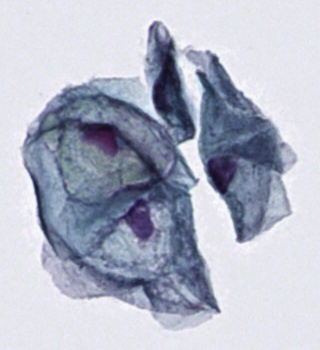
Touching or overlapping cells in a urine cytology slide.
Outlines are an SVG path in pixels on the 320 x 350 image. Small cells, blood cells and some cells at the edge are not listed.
- d="M153 17L145 26L140 43V66L148 111L157 126L179 147L198 134L199 123L182 84L174 36L164 23Z": superficial squamous epithelial cell
- d="M187 49L184 55L198 70L204 89L200 100L198 155L204 163L209 183L228 206L235 236L239 242L247 243L292 213L280 175L284 171L283 157H287L294 164V154L282 141L274 123L232 85L214 53Z": superficial squamous epithelial cell
- d="M134 79L98 77L84 84L72 85L55 96L26 129L22 161L34 183L36 217L48 239V246L60 258L77 259L99 248L116 229L131 204L152 189L166 187L171 191L186 193L198 181L196 173L190 169L184 155L178 151L166 131L139 105L144 90Z": superficial squamous epithelial cell
- d="M69 195L62 213L47 232L40 256L43 267L52 275L60 291L72 299L115 297L136 307L150 309L162 327L173 331L197 327L219 313L220 307L214 297L209 268L198 247L192 201L188 191L173 181L158 179L149 183L116 187L104 193Z": superficial squamous epithelial cell
In this view: 4 superficial squamous cells.